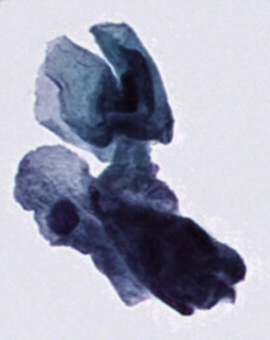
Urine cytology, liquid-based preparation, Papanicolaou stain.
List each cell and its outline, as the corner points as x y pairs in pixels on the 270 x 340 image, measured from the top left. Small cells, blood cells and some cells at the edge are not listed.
- [94 26 93 33 100 40 118 79 116 89 103 107 102 129 141 143 170 144 177 136 176 116 165 88 161 66 129 21 118 21 110 26]: superficial squamous epithelial cell
- [61 35 48 54 35 85 36 122 97 160 115 163 125 156 136 134 136 114 130 93 121 75 111 64 92 55 74 38]: superficial squamous epithelial cell
- [25 154 19 163 13 194 20 207 34 213 43 238 54 246 68 246 88 254 97 270 111 280 122 301 129 306 141 304 149 292 119 247 120 238 131 224 113 196 91 174 87 162 77 152 63 146 42 146]: superficial squamous epithelial cell
In this view: 3 superficial squamous cells.